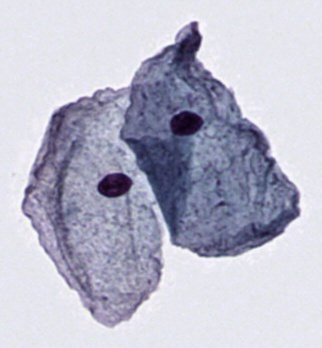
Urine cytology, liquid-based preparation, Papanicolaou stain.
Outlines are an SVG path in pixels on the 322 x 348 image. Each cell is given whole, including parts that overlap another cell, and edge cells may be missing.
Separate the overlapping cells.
In this view: 2 superficial squamous cells.
Superficial squamous cell at d="M192 22L180 30L171 46L147 58L138 67L127 92L128 102L121 126V138L144 172L160 203L169 242L173 246L187 248L207 258L238 256L279 236L300 216L301 196L297 186L283 173L271 155L264 134L244 118L230 89L197 60L201 32L198 23Z"
Superficial squamous cell at d="M105 88L54 112L31 168L21 209L37 231L43 249L68 285L78 293L83 306L98 323L113 328L128 319L152 295L161 281L165 224L159 208H161L166 220L178 215L185 204L191 168L189 146L185 140L172 135L145 105L135 100L130 90Z"